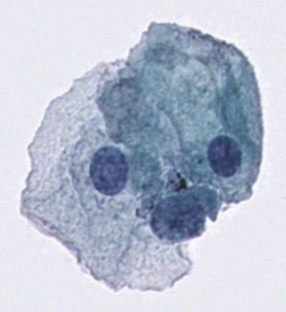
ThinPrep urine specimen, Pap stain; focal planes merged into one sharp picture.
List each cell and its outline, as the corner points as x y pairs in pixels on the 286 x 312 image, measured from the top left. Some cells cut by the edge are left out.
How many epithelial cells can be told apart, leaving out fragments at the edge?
In this view: 2 superficial squamous cells and 1 urothelial cell.
- [155 22 146 29 131 49 125 65 104 83 98 92 99 113 108 135 125 146 131 162 141 176 146 175 154 165 163 166 192 192 208 215 215 216 223 204 239 204 249 198 259 175 265 128 261 96 253 66 237 46 195 28]: superficial squamous epithelial cell
- [102 62 81 76 70 91 47 106 43 122 29 145 31 172 27 177 19 210 39 231 64 243 75 254 83 270 112 289 167 290 190 272 193 260 185 243 204 232 208 222 221 210 222 200 219 194 206 184 191 182 182 170 181 135 160 93 131 63]: superficial squamous epithelial cell
- [208 187 185 186 157 198 149 210 151 230 160 239 175 244 184 244 201 236 205 224 217 216 221 209 220 198]: urothelial cell